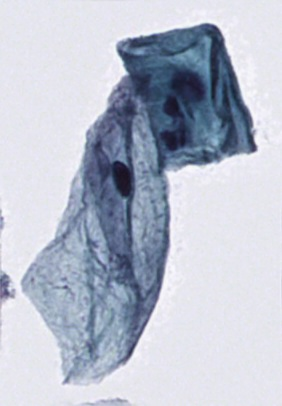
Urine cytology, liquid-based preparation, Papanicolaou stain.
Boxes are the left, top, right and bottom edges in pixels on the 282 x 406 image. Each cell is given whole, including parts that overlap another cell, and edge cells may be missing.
Superficial squamous cells: left=115, top=23, right=257, bottom=171; left=21, top=73, right=197, bottom=385
Cells identified: 2 superficial squamous cells.